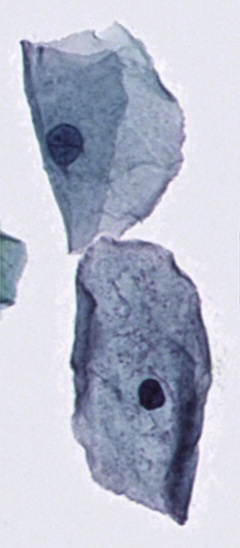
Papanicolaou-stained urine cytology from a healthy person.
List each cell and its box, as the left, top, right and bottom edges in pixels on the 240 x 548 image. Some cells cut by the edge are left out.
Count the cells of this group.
In this view: 2 superficial squamous cells.
1. Superficial squamous cell: left=22, top=22, right=184, bottom=254
2. Superficial squamous cell: left=70, top=238, right=212, bottom=524